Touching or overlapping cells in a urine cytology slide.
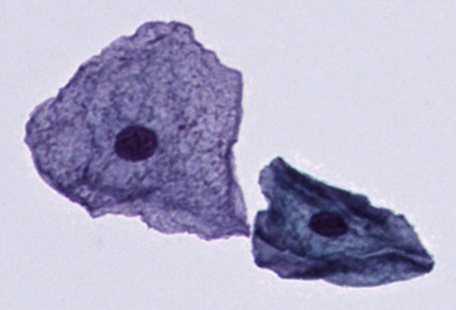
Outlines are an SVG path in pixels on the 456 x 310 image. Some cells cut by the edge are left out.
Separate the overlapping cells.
2 superficial squamous cells.
- d="M30 114L24 129V142L32 153L35 169L58 193L83 206L93 217H140L155 231L171 235L192 233L207 241L249 233L246 205L234 163V145L242 121V76L238 69L221 64L213 52L199 44L194 38L192 29L186 24L150 21L141 26L134 35L118 38L104 51L82 63L68 85L56 97L40 103Z": superficial squamous cell
- d="M258 174V186L267 199V206L254 217L252 256L254 263L262 269H268L282 279H320L340 287H383L415 279L434 269L432 255L424 249L414 227L402 215L372 206L360 193L326 185L292 169L282 159L270 162Z": superficial squamous cell